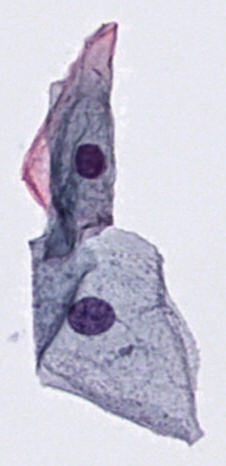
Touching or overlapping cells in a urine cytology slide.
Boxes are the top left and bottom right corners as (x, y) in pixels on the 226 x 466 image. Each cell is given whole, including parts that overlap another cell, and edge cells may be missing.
Superficial squamous cells: (22, 20), (118, 261); (31, 213), (203, 443)
In this view: 2 superficial squamous cells.